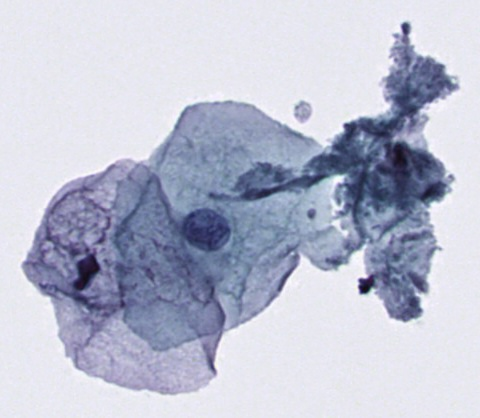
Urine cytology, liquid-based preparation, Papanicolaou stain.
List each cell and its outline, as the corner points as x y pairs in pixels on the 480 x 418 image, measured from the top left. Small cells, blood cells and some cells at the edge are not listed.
- [250 103 220 101 196 103 186 107 168 139 153 152 148 163 138 163 132 167 116 187 112 202 114 223 110 231 112 274 122 303 122 315 129 328 155 347 169 349 188 339 215 337 223 329 234 329 268 307 282 290 299 262 301 251 321 268 330 269 345 262 362 243 359 236 342 237 332 228 332 173 320 143 308 135 302 135 280 124]: superficial squamous epithelial cell
- [68 182 59 188 49 201 42 223 34 235 32 248 20 267 32 285 54 301 58 333 73 363 82 372 127 389 148 389 166 395 192 393 209 384 216 377 214 356 219 337 226 327 223 307 216 297 216 271 224 260 223 251 203 242 188 231 172 207 158 175 146 164 122 159 101 173]: superficial squamous epithelial cell
In this view: 2 superficial squamous cells.